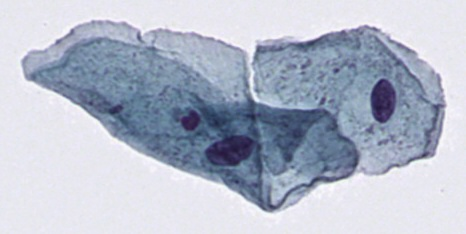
Urine cytology, liquid-based preparation, Papanicolaou stain.
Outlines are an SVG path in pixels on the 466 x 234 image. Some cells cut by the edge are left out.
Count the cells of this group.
Cells identified: 3 superficial squamous cells.
1. Superficial squamous epithelial cell: d="M441 77L412 49L369 25L333 31L309 41H300L293 37L263 40L255 49L253 57L254 95L259 103L271 107L277 113L265 133L268 144L284 153L307 149L335 165L365 175H383L395 167L429 159L437 153L447 108Z"
2. Superficial squamous epithelial cell: d="M21 63V69L29 81L78 104L101 121L119 141L174 167L188 170L186 151L188 149H207L218 141L242 135L252 137L258 142L261 158L271 167L300 165L307 158L322 161L337 159L334 145L318 137L319 124L313 116L255 104L249 90L248 54L234 45L211 37L169 29H153L141 34L129 24L119 21H88L47 49L27 54Z"
3. Superficial squamous epithelial cell: d="M133 104L137 115L149 113L150 116L142 119L126 139L131 146L179 170L223 183L270 213L293 206L315 187L349 178L359 167V155L355 145L339 131L331 115L321 111H299L251 101L225 103L209 95L207 86L198 74L164 57H159L167 74V82L147 92Z"